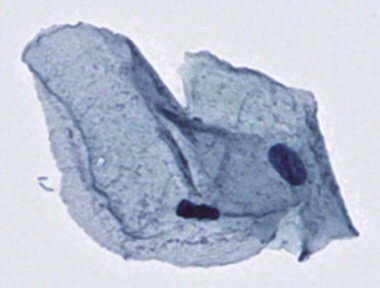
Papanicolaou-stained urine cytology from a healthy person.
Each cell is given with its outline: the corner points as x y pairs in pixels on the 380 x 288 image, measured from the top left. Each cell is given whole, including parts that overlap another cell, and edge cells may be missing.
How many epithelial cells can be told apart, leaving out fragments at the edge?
In this view: 2 superficial squamous cells.
- [29 43 24 51 24 62 34 76 38 98 44 106 52 154 62 171 60 197 75 221 98 244 127 260 159 260 184 268 226 266 242 262 277 245 283 224 296 211 297 200 293 187 267 145 246 132 235 132 207 123 185 109 167 89 133 41 124 35 80 22 46 28]: superficial squamous epithelial cell
- [185 55 180 66 186 100 186 112 182 121 186 136 184 152 198 198 222 215 248 224 267 248 290 252 301 262 306 262 334 240 350 240 356 237 358 232 351 222 338 182 332 174 326 144 318 125 318 106 312 92 284 86 256 70 236 68 212 52 198 50]: superficial squamous epithelial cell